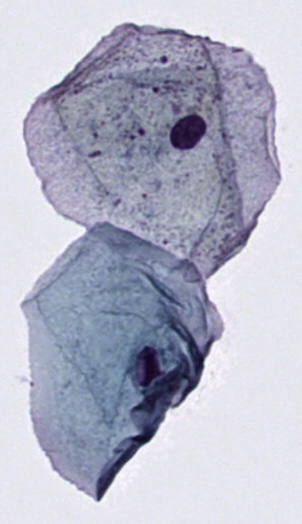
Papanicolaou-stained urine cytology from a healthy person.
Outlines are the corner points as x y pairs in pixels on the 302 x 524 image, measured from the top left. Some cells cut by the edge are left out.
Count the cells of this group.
Cells identified: 2 superficial squamous cells.
Superficial squamous epithelial cell at [119 24 97 43 65 80 35 100 23 124 27 156 40 180 42 194 61 216 85 227 89 234 103 240 115 252 142 262 155 271 172 272 187 280 203 282 204 278 215 273 229 258 242 250 257 226 259 216 278 188 281 168 275 146 275 94 264 69 242 48 230 48 174 28 137 26 130 22]
Superficial squamous epithelial cell at [109 224 100 224 89 229 84 236 68 245 21 302 24 316 29 323 29 411 35 435 58 475 96 500 102 499 120 467 152 439 167 410 180 405 197 386 205 358 212 344 225 329 223 319 207 296 202 274 193 264 177 260 156 245 148 244]